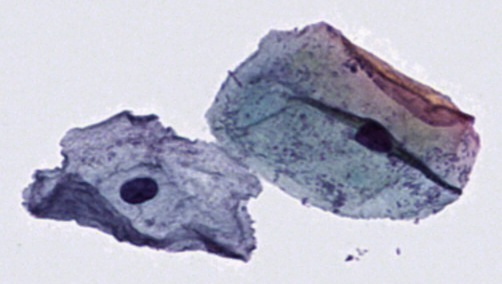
Touching or overlapping cells in a urine cytology slide.
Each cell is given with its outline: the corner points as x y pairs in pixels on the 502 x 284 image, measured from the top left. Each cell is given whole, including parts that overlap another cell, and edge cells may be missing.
- [205 114 211 134 234 160 303 203 347 218 393 218 417 222 433 215 463 194 481 147 481 140 473 129 473 118 456 107 448 97 401 74 380 57 355 46 325 22 309 24 299 30 267 32 255 54 223 82]: superficial squamous epithelial cell
- [21 195 25 210 36 218 69 220 84 228 107 232 121 242 136 246 147 246 165 252 201 250 249 262 257 246 249 201 257 196 263 185 253 172 223 146 205 140 188 140 163 126 157 116 138 116 124 110 97 124 71 129 61 138 63 168 60 170 37 171]: superficial squamous epithelial cell
Cells identified: 2 superficial squamous cells.